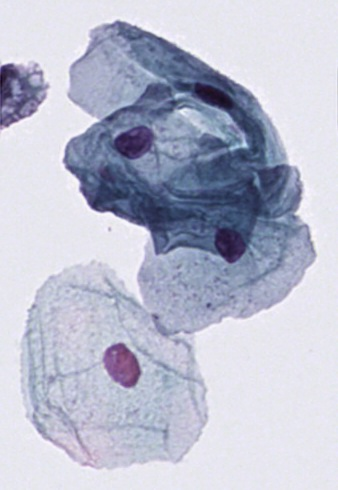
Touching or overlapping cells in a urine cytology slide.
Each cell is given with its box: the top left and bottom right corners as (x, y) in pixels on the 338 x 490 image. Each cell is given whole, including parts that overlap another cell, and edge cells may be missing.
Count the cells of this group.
Cells identified: 4 superficial squamous cells.
1. Superficial squamous epithelial cell: (67, 20), (292, 215)
2. Superficial squamous epithelial cell: (65, 83), (263, 257)
3. Superficial squamous epithelial cell: (134, 133), (317, 335)
4. Superficial squamous epithelial cell: (21, 261), (209, 469)